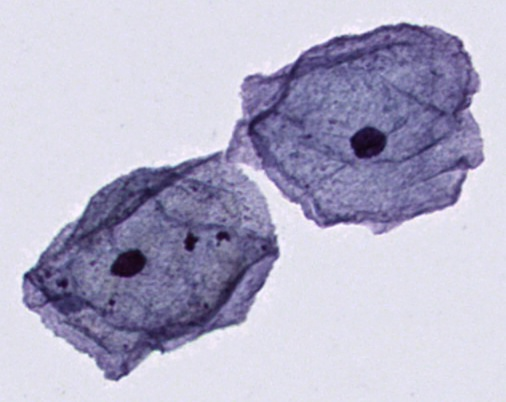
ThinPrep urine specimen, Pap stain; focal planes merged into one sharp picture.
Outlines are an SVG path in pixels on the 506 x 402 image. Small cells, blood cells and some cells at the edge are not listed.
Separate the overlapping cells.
In this view: 2 superficial squamous cells.
Superficial squamous cell at d="M458 37L437 27H419L411 23L383 25L363 35H341L306 50L295 63L273 75L253 73L245 78L241 85L243 115L235 125L226 157L239 165L265 171L277 189L289 201L298 203L304 215L320 227L349 223L363 225L380 235L411 218L446 208L457 200L468 172L485 160L479 125L469 112V105L481 81L471 57Z"
Superficial squamous cell at d="M226 154L211 153L165 167H139L118 177L94 194L85 213L77 221L60 230L36 265L23 277V303L26 308L35 311L47 329L92 358L108 380L117 381L123 378L153 351H174L208 331L235 327L247 319L257 293L279 256V246L271 213L260 188Z"